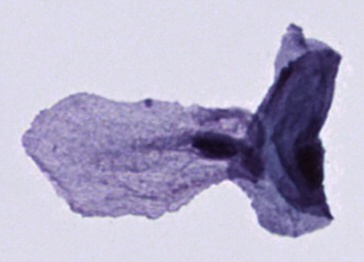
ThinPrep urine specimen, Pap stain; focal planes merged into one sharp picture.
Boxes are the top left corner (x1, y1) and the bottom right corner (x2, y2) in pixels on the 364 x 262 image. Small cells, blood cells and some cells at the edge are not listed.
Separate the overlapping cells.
In this view: 2 superficial squamous cells.
Superficial squamous cells: x1=244, y1=23, x2=340, y2=237; x1=22, y1=93, x2=266, y2=219